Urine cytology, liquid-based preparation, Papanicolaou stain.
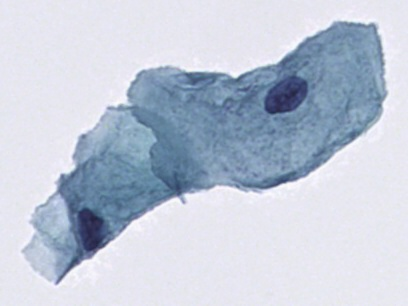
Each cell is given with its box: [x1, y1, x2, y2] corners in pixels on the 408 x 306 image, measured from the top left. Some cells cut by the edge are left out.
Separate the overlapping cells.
2 superficial squamous cells.
- [127, 21, 388, 193]: superficial squamous epithelial cell
- [24, 103, 210, 283]: superficial squamous epithelial cell